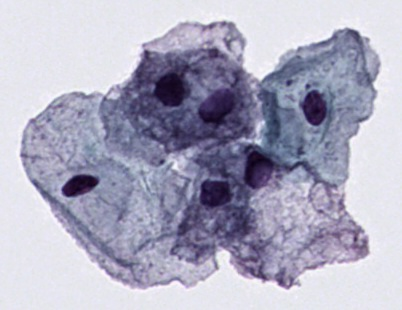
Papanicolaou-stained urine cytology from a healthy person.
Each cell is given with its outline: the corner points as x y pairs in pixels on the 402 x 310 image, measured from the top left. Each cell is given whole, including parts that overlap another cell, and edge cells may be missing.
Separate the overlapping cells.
Cells identified: 5 superficial squamous cells.
Superficial squamous cell at [231 21 215 21 208 25 187 21 143 45 135 73 126 83 117 85 106 93 101 103 101 119 113 144 124 147 150 165 163 165 198 145 244 141 253 136 255 127 263 116 263 89 261 81 244 69 245 37]
Superficial squamous cell at [346 27 337 29 325 41 285 52 274 70 262 81 259 102 263 123 259 141 274 169 297 169 310 181 323 181 332 185 343 185 348 178 351 158 349 143 362 123 373 113 377 98 374 83 381 65 373 45 362 34]
Superficial squamous cell at [29 121 23 131 20 152 21 163 28 179 44 196 58 222 110 278 134 289 148 289 167 283 194 287 219 269 219 246 193 203 192 180 184 171 173 168 165 151 137 129 118 92 113 91 107 95 79 91 65 93]
Superficial squamous cell at [237 113 226 114 214 128 199 135 185 156 169 169 166 175 166 220 174 233 175 253 182 260 203 261 220 258 236 248 254 242 270 224 274 171 258 133]
Superficial squamous cell at [249 152 243 163 241 193 219 215 217 222 218 245 231 255 237 273 247 279 271 281 281 288 289 289 296 284 298 276 306 271 325 265 355 262 369 254 367 234 348 213 341 185 319 181 302 165 283 169 261 147 255 147]